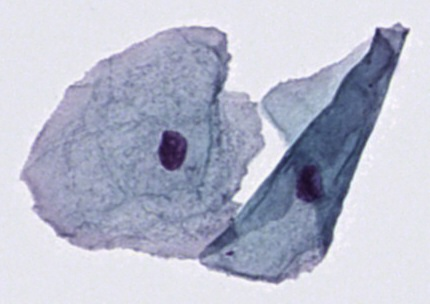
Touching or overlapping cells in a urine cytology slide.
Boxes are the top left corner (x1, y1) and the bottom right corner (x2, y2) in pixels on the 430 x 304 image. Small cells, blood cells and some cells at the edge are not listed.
Superficial squamous cells: x1=21, y1=26, x2=265, y2=260; x1=201, y1=22, x2=409, y2=285
In this view: 2 superficial squamous cells.